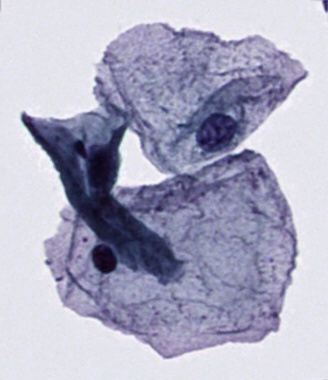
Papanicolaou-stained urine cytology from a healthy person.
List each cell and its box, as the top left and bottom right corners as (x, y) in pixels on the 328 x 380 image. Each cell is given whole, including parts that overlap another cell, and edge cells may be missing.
1. Superficial squamous epithelial cell: (94, 22), (307, 178)
2. Superficial squamous epithelial cell: (20, 100), (186, 282)
3. Superficial squamous epithelial cell: (46, 152), (298, 358)
In this view: 3 superficial squamous cells.